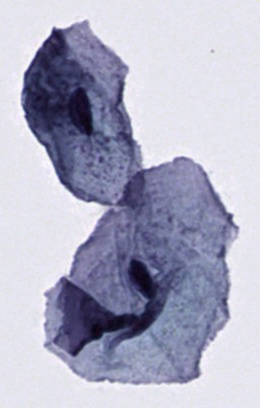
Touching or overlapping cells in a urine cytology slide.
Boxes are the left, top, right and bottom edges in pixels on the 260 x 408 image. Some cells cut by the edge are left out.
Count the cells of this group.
2 superficial squamous cells.
Superficial squamous cell at left=20, top=20, right=144, bottom=208
Superficial squamous cell at left=44, top=156, right=240, bottom=384